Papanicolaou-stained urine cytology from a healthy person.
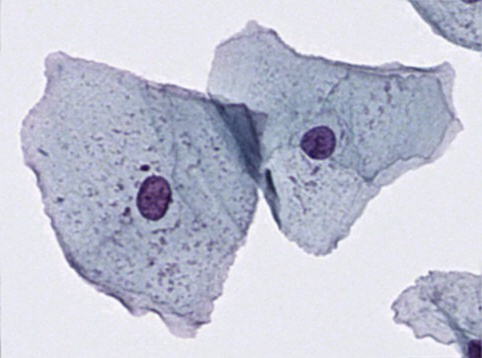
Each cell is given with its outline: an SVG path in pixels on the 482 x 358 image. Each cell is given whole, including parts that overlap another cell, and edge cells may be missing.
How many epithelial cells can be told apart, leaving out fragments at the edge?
Cells identified: 2 superficial squamous cells.
- d="M253 21L217 46L207 79L205 99L208 112L232 147L243 171L261 187L281 233L308 254L324 257L347 236L369 201L381 188L407 171L427 165L442 156L461 133L463 125L455 113L451 99L455 70L449 63L430 69L408 67L401 63L369 67L300 55L284 43L275 31Z": superficial squamous epithelial cell
- d="M56 51L44 62L45 93L21 125V151L25 164L37 178L43 197V209L50 219L61 250L68 263L86 282L121 301L131 315L141 317L157 313L171 333L182 339H192L213 315L214 303L223 291L235 255L247 239L259 204V189L265 161V150L261 141L263 121L257 113L242 103L223 101L203 91L171 83L147 81L135 73Z": superficial squamous epithelial cell